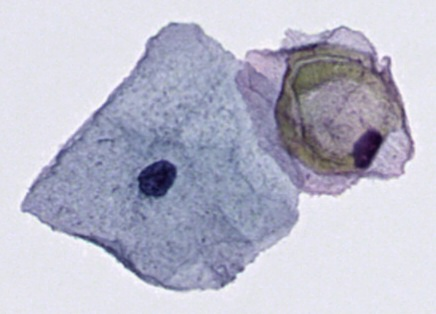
Touching or overlapping cells in a urine cytology slide.
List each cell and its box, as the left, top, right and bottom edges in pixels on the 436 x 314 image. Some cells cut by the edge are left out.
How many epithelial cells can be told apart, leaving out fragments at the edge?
In this view: 2 superficial squamous cells.
Superficial squamous cell at left=236, top=26, right=416, bottom=195
Superficial squamous cell at left=21, top=21, right=306, bottom=291